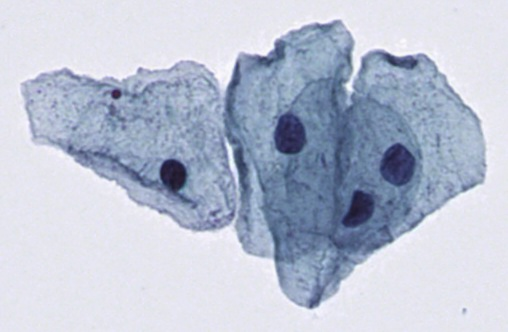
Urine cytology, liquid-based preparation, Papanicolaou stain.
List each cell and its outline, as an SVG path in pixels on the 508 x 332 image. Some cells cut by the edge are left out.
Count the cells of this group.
4 superficial squamous cells.
Superficial squamous epithelial cell at d="M338 20L326 24H308L292 30L276 41L270 53L257 56L241 52L236 60L234 74L224 98V126L234 150V162L240 183V200L234 228L240 243L250 255L291 260L315 254L328 245L338 228L342 212V181L354 144L350 96L346 90L352 72L354 42L347 27Z"
Superficial squamous epithelial cell at d="M22 84L20 94L24 98L30 134L38 146L64 150L70 158L99 177L118 182L136 204L170 216L184 229L193 232H216L230 226L235 220L242 204V187L234 176L228 155V141L234 120L219 82L204 65L184 60L166 70H139L126 80H98L78 76L64 68L41 74Z"
Superficial squamous epithelial cell at d="M424 54L394 56L385 50H374L364 54L352 81V92L344 98L327 126L313 134L294 158L288 187L293 225L289 233L278 240L276 258L283 266H302L309 269L318 295L323 300L336 292L356 265L413 230L428 214L458 194L480 184L486 176V143L479 118L452 90L435 63Z"
Superficial squamous epithelial cell at d="M315 78L294 100L285 125L284 146L290 166L287 188L288 217L292 234L303 242H337L353 252L371 251L393 236L417 204L425 181L424 148L415 132L395 117L381 101L340 81Z"